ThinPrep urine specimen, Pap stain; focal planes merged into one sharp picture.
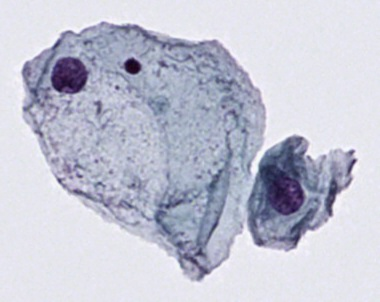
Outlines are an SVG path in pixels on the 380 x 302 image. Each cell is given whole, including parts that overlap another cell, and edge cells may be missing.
- d="M66 32L52 47L24 65L22 79L26 93L22 117L36 134L50 169L65 190L110 223H116L133 235L160 245L179 262L185 276L192 281H200L226 261L234 239L240 235L248 219L254 180L252 165L263 149L266 109L259 90L236 59L216 39L187 41L149 31L131 23L116 25L106 21L86 27L78 33Z": superficial squamous epithelial cell
- d="M354 149H334L322 157H312L307 138L300 135H292L272 145L262 155L250 193L246 226L254 243L266 249L292 251L306 234L324 227L332 215L335 199L351 185L352 168L356 163Z": superficial squamous epithelial cell
2 superficial squamous cells.